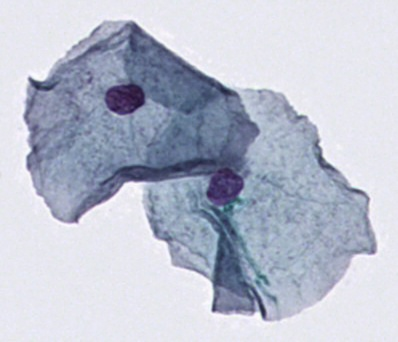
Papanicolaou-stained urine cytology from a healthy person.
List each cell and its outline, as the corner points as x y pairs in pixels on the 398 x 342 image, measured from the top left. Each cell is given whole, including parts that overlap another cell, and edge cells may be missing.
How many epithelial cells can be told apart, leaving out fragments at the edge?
2 superficial squamous cells.
- [239 93 227 89 179 58 135 23 103 22 89 36 74 44 53 65 44 80 30 79 27 82 23 118 29 127 31 151 27 167 33 185 56 219 62 223 77 223 91 207 113 197 123 183 150 183 198 177 229 167 243 157 257 133]: superficial squamous epithelial cell
- [228 89 211 105 182 113 173 129 154 145 146 165 137 176 139 181 145 183 143 208 155 237 167 243 172 263 181 269 193 270 210 278 213 283 211 309 214 313 257 313 267 321 280 321 322 300 344 275 354 255 371 255 376 251 377 241 369 222 369 195 349 185 331 163 327 163 323 157 317 127 311 119 296 112 281 93 271 89]: superficial squamous epithelial cell